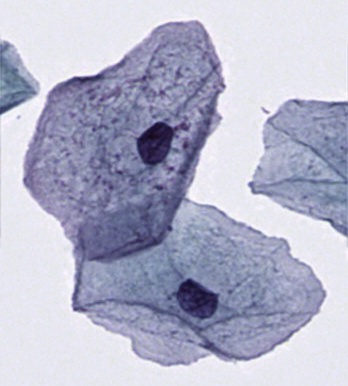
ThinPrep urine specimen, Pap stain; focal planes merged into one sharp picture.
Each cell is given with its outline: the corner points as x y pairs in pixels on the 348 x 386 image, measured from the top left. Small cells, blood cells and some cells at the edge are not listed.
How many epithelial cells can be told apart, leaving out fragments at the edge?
Cells identified: 2 superficial squamous cells.
Superficial squamous epithelial cell at [199 21 164 23 116 65 107 67 94 77 76 77 58 83 46 95 44 109 26 151 22 179 25 188 38 204 63 224 66 235 76 250 90 258 119 259 152 247 166 237 176 210 196 175 196 165 203 145 212 131 220 125 217 103 224 87 222 67 208 31]
Superficial squamous epithelial cell at [74 238 76 268 72 309 86 315 98 327 128 337 139 358 168 367 189 365 206 355 214 355 222 361 230 362 263 356 306 325 318 313 326 297 326 290 312 269 291 254 286 240 269 237 256 228 235 221 212 205 202 205 171 193 158 193 150 199 94 215 83 223]